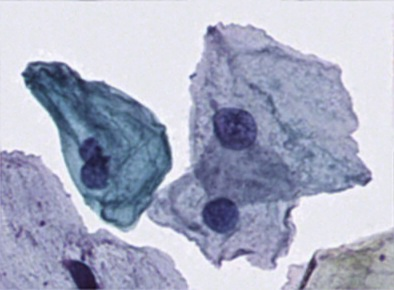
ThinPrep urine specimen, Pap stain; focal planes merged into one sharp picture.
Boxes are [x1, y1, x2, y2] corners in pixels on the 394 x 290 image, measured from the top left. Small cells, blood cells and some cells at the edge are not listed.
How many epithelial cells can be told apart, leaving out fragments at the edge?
Cells identified: 3 superficial squamous cells.
- [189, 25, 371, 205]: superficial squamous cell
- [23, 61, 173, 231]: superficial squamous cell
- [147, 146, 297, 271]: superficial squamous cell